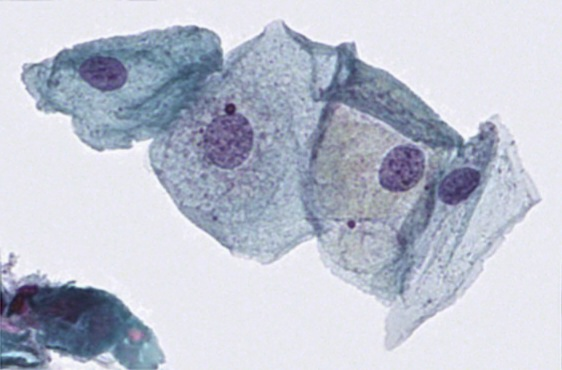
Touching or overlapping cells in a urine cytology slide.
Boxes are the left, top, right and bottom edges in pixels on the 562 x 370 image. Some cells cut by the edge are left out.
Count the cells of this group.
Cells identified: 4 superficial squamous cells.
Superficial squamous cells: left=21, top=25, right=223, bottom=151; left=149, top=21, right=382, bottom=264; left=299, top=43, right=473, bottom=309; left=317, top=119, right=541, bottom=351